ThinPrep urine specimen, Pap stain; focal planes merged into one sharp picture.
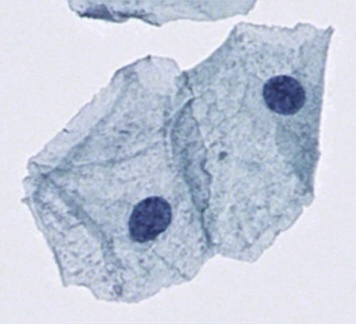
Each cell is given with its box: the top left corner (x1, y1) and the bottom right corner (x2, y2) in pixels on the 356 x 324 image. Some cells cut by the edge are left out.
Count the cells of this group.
Cells identified: 2 superficial squamous cells.
Superficial squamous cells: x1=168, y1=22, x2=332, y2=262; x1=24, y1=56, x2=218, y2=302